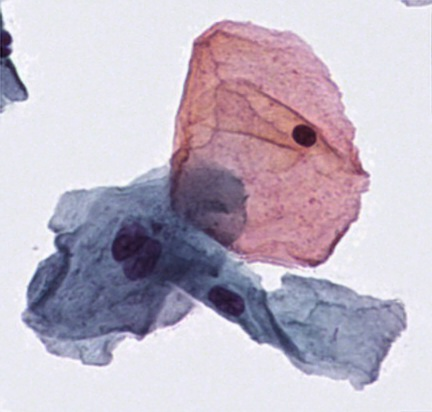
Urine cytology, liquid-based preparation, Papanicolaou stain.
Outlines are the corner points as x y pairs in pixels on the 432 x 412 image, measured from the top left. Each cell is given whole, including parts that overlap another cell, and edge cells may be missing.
- [222 20 201 33 192 45 188 75 174 122 174 150 170 159 170 200 186 224 212 237 240 259 283 268 317 268 329 259 348 228 360 216 360 198 370 186 368 172 362 167 354 142 356 131 344 110 340 88 323 61 294 33 263 28 248 22]: superficial squamous cell
- [238 177 217 164 188 154 176 154 169 166 155 168 140 175 128 186 102 186 64 192 56 203 56 210 48 224 54 234 56 249 40 262 28 284 28 306 22 314 24 324 39 335 54 355 74 358 91 366 108 366 112 360 114 346 123 338 130 336 140 340 158 328 179 323 193 308 195 300 216 282 229 250 243 230 246 219 246 194]: superficial squamous cell
- [150 254 160 275 196 300 220 322 245 332 253 342 261 346 279 350 293 369 309 371 319 379 342 381 365 391 377 378 386 352 409 319 410 308 400 300 370 295 350 282 321 277 313 272 295 271 281 275 278 284 269 287 256 280 255 262 239 250 203 242 176 241 161 244]: superficial squamous cell
3 superficial squamous cells.